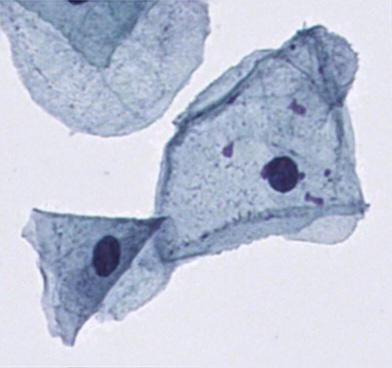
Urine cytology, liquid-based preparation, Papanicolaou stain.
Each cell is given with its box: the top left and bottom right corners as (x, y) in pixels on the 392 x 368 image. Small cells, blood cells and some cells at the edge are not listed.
Superficial squamous cells: (155, 26), (368, 264); (22, 210), (178, 346)
Cells identified: 2 superficial squamous cells.